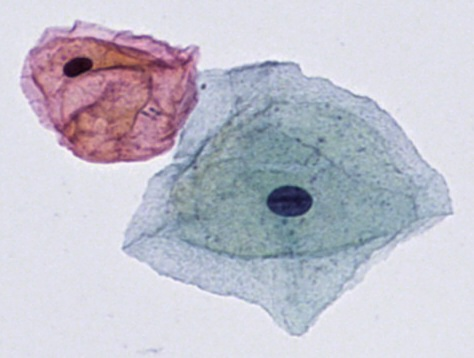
ThinPrep urine specimen, Pap stain; focal planes merged into one sharp picture.
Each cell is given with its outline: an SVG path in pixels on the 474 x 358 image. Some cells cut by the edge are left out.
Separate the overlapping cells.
2 superficial squamous cells.
Superficial squamous cell at d="M47 27L24 57L19 88L40 123L55 133L65 149L85 162L112 165L123 161H149L168 153L174 147L179 131L199 102L201 53L197 47H175L149 35L113 31L88 21H77L69 27Z"
Superficial squamous cell at d="M203 71L195 82L197 101L181 134L175 159L149 180L141 205L129 222L123 237V249L128 256L148 264L157 273L197 285L212 293L232 295L261 305L280 328L291 335H303L309 331L325 307L345 291L359 285L369 269L387 257L397 243L422 234L452 213L453 203L445 180L422 159L394 118L371 98L343 90L327 79L303 77L299 68L290 61H263L225 71Z"